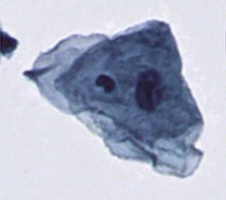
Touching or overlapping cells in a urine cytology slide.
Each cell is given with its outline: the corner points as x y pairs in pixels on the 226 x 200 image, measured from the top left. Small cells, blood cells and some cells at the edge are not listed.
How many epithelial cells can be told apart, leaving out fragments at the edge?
Cells identified: 2 superficial squamous cells.
1. Superficial squamous epithelial cell: [164 18 148 19 100 41 54 82 73 117 103 138 117 157 138 162 155 162 154 150 160 142 188 132 197 121 196 104 183 75 183 55 171 25]
2. Superficial squamous epithelial cell: [37 56 32 64 34 85 53 112 69 118 91 111 91 118 101 131 117 141 133 141 147 149 153 158 155 169 160 173 170 176 193 176 201 166 205 155 194 144 202 129 203 116 175 48 171 44 146 42 132 36 109 37 93 32 89 35 74 34]